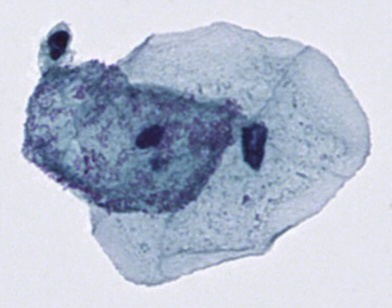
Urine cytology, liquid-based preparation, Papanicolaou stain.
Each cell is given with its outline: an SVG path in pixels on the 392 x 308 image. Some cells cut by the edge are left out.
Superficial squamous cell at d="M42 76L28 102L24 127V155L92 206H104L116 212L158 214L186 205L207 184L236 136L235 114L227 106L198 104L168 88L132 84L118 68L104 66L100 62L52 70Z"
Superficial squamous cell at d="M320 50L288 38H270L228 22H217L184 32L153 34L120 60L117 66L107 68L75 108L74 131L84 173L82 195L90 204L92 233L121 275L142 286H161L180 276L222 262L264 254L278 237L324 208L332 196L362 168L370 152V125L355 96L333 63Z"
In this view: 2 superficial squamous cells.